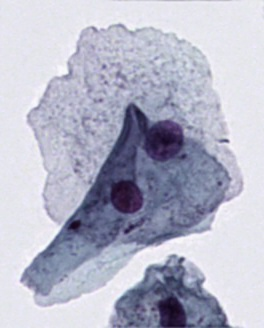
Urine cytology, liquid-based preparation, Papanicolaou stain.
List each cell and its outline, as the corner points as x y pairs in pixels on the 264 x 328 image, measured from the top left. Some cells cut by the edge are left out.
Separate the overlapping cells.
In this view: 3 superficial squamous cells.
1. Superficial squamous epithelial cell: [87 28 80 36 76 53 69 59 69 73 53 78 38 106 27 114 27 120 44 157 46 183 42 203 48 214 60 225 86 239 89 245 108 246 121 240 131 240 135 244 160 244 181 235 189 225 204 219 219 204 239 195 239 168 227 145 229 130 222 114 219 94 212 88 211 63 203 50 175 35 162 34 157 30 127 32 119 25 112 25 103 31]
2. Superficial squamous epithelial cell: [196 139 179 138 154 124 135 105 131 105 127 110 121 137 111 149 90 191 51 244 28 263 20 274 19 281 33 289 35 302 40 307 51 308 79 299 84 292 105 288 128 259 140 249 160 239 210 233 221 199 230 186 230 174]
3. Superficial squamous epithelial cell: [228 318 218 298 206 290 206 278 200 268 184 257 172 256 161 264 148 267 144 278 116 300 110 326 226 327]